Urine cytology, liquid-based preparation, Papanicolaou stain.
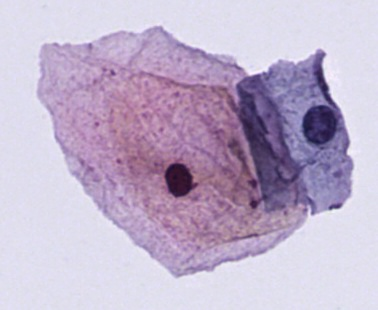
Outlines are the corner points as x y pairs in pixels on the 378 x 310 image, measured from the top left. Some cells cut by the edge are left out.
1. Superficial squamous epithelial cell: [317 49 305 60 297 63 277 61 264 74 245 79 237 89 237 113 251 147 261 193 266 201 276 207 299 205 311 213 324 213 339 208 349 199 355 163 347 153 351 139 343 113 326 83 323 70 325 51]
2. Superficial squamous epithelial cell: [41 47 41 75 37 84 37 96 53 119 55 138 69 170 85 187 101 213 119 225 171 274 184 277 197 271 208 271 227 261 239 261 251 255 265 253 281 243 309 217 309 195 297 163 287 153 279 136 277 112 263 76 250 77 229 55 213 55 183 45 161 27 152 27 137 35 129 31 119 31 92 43 45 43]
In this view: 2 superficial squamous cells.